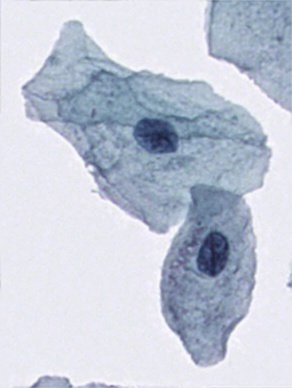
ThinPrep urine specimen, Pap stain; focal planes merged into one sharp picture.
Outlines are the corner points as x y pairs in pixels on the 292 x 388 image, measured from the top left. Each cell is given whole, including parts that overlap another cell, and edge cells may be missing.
1. Superficial squamous epithelial cell: [22 88 22 95 26 100 26 116 31 120 48 124 78 150 88 164 101 196 159 234 170 232 182 220 207 218 235 198 258 190 270 167 272 152 266 134 246 110 218 96 206 81 174 80 153 72 134 72 112 62 76 20 65 23 43 68]
2. Superficial squamous epithelial cell: [199 184 190 193 187 218 172 240 162 266 160 305 166 324 175 331 198 366 209 368 223 361 228 352 229 335 250 310 258 261 252 212 245 201 218 186]
In this view: 2 superficial squamous cells.